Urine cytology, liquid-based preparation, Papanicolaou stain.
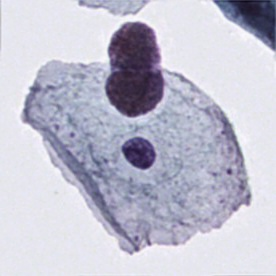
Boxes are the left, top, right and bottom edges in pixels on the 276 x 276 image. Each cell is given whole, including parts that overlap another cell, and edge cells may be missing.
1. Superficial squamous epithelial cell: left=106, top=19, right=167, bottom=118
2. Superficial squamous epithelial cell: left=20, top=60, right=252, bottom=254
In this view: 2 superficial squamous cells.